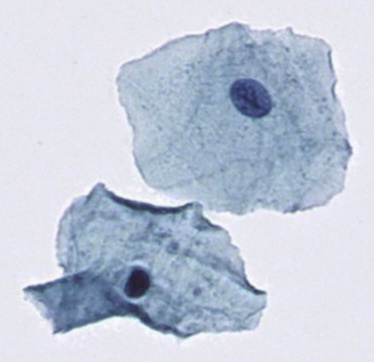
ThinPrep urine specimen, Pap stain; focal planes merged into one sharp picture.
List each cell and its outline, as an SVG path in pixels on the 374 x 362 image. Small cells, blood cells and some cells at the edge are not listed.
Superficial squamous cell at d="M122 66L117 75V91L133 129L135 163L145 183L159 193L181 201H197L207 211L246 215L255 209L293 213L321 207L342 190L347 163L351 158V145L347 137L343 109L335 94L337 79L331 64V49L325 40L295 35L289 29L253 31L242 23H231L199 35L179 37L147 56Z"
Superficial squamous cell at d="M23 291L26 299L36 306L57 333L111 317H133L149 328L179 339H188L201 333L251 331L261 323L263 309L267 304L265 292L248 280L243 257L228 230L209 219L201 204L158 205L131 201L118 196L101 183L86 196L75 199L59 222L55 252L57 263L65 275L49 283L30 285Z"
Cells identified: 2 superficial squamous cells.